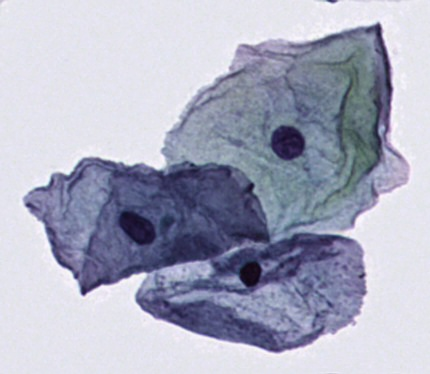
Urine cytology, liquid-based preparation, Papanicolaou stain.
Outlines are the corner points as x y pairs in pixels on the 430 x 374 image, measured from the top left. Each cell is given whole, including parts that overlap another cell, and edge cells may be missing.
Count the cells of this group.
In this view: 3 superficial squamous cells.
- [381 26 373 24 305 43 265 41 259 45 239 45 231 61 230 71 190 100 175 127 165 136 163 155 167 167 163 171 163 178 170 196 185 209 207 219 229 245 297 245 311 237 350 230 363 211 373 208 379 197 387 191 393 191 405 184 410 175 410 167 402 154 389 144 393 74]: superficial squamous epithelial cell
- [28 200 29 206 45 225 53 257 58 264 74 273 82 293 89 293 101 285 110 285 131 275 159 270 174 263 207 259 231 245 246 242 263 231 263 215 247 181 239 174 223 167 179 165 159 171 143 163 124 165 98 157 86 157 71 175 55 181 44 196 33 194]: superficial squamous epithelial cell
- [363 250 357 242 345 236 296 233 281 241 263 241 236 247 217 255 180 259 167 264 143 281 137 292 137 303 159 320 205 337 230 343 246 343 267 351 290 351 307 346 323 335 341 330 357 319 367 293]: superficial squamous epithelial cell